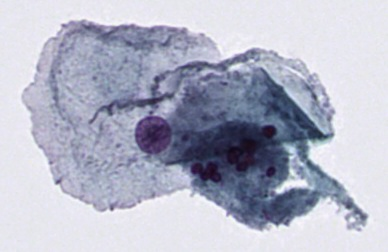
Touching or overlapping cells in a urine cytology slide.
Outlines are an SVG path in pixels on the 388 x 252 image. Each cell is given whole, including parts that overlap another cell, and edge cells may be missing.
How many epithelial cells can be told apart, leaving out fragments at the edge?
2 superficial squamous cells.
Superficial squamous cell at d="M22 93L24 106L30 110L33 140L46 154L56 186L99 212L133 208L144 200L188 188L190 169L194 164L219 157L223 144L229 137L254 133L251 127L232 121L234 87L222 69L217 46L205 35L176 26H103L87 20H74L65 24L56 36L44 44L36 66V78Z"
Superficial squamous cell at d="M330 100L315 76L300 62L277 50L260 49L228 60L194 77L168 107L160 123L155 147L169 167H182V164L191 161H242L331 142L335 133Z"